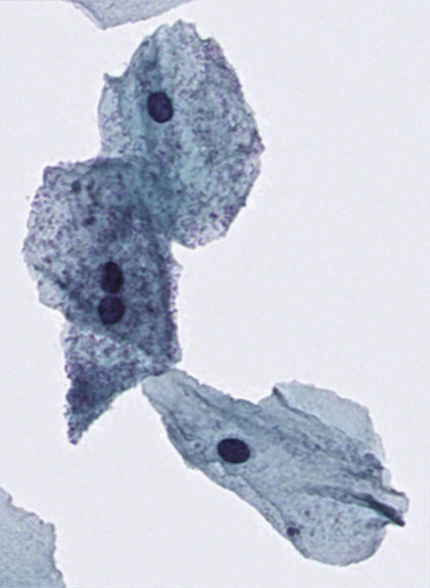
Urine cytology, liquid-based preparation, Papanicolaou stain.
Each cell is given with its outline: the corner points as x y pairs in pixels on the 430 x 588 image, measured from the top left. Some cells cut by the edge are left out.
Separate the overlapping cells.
3 superficial squamous cells.
Superficial squamous cell at [177 20 157 29 139 46 124 74 105 76 97 108 101 155 93 164 123 193 135 216 153 232 187 248 200 248 225 235 245 204 261 170 263 144 257 122 243 96 241 83 224 58 220 45 211 38 199 38 192 23]
Superficial squamous cell at [149 164 101 156 86 162 48 166 43 172 43 183 33 197 27 216 27 238 23 243 23 259 37 284 39 302 56 309 67 319 67 325 61 333 61 344 65 349 65 371 71 383 65 402 67 436 74 444 115 398 135 387 144 377 177 364 182 355 177 338 177 292 181 266 171 250 179 199 175 188 158 169]
Superficial squamous cell at [141 385 143 394 161 416 167 436 186 465 200 471 217 486 227 489 254 507 305 558 332 566 350 566 372 557 379 550 388 530 393 526 404 524 409 499 392 485 390 472 383 459 381 438 371 423 368 409 359 403 317 386 302 382 281 382 267 398 253 404 205 386 175 368 150 376]